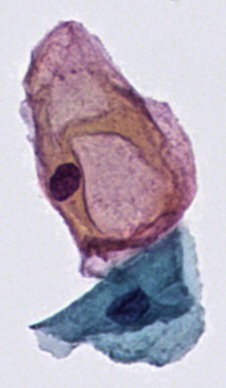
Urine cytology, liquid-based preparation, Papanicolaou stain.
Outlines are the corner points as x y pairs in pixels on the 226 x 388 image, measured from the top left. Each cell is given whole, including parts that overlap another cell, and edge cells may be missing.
1. Superficial squamous cell: [68 21 53 29 31 52 30 67 24 77 25 98 19 106 28 143 35 156 35 171 42 193 54 202 76 243 81 258 80 275 117 279 135 258 177 237 180 222 195 200 198 181 189 143 174 110 162 102 150 101 138 95 101 39 93 36 80 22]
2. Superficial squamous cell: [189 229 185 226 175 227 110 272 89 294 75 300 55 318 30 327 38 339 39 349 62 360 82 345 92 343 108 357 124 365 151 362 158 367 167 366 179 354 189 351 206 329 202 281 194 262 196 247]
Cells identified: 2 superficial squamous cells.